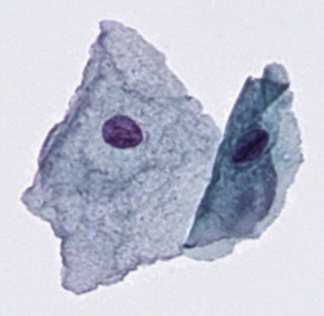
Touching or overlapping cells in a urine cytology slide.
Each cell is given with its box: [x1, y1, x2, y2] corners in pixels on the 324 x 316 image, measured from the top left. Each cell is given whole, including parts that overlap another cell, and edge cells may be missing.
Superficial squamous cells: [21, 20, 221, 294]; [184, 63, 304, 256]
Cells identified: 2 superficial squamous cells.